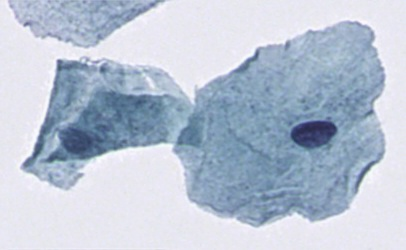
Touching or overlapping cells in a urine cytology slide.
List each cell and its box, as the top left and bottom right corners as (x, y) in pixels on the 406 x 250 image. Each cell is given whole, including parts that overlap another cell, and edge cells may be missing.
Superficial squamous cells: (173, 21), (385, 227); (21, 59), (197, 189)
2 superficial squamous cells.